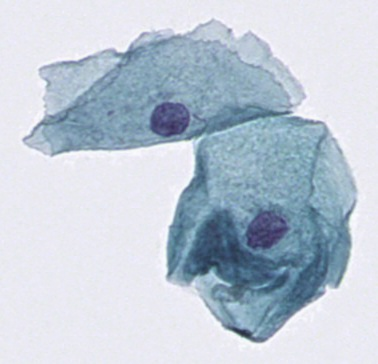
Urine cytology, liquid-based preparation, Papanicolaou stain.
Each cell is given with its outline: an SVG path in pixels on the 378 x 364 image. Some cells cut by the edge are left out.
- d="M305 92L289 69L274 58L270 44L254 31L237 40L224 23L207 22L184 36L180 30L171 33H147L139 37L125 53L114 48L74 62L49 66L40 73L48 87L45 90L43 120L34 133L23 138L22 142L32 151L50 158L76 151L94 153L138 150L164 142L198 139L251 122L259 124L274 117L292 114L304 102Z": superficial squamous epithelial cell
- d="M223 107L212 112L196 133L193 178L185 188L167 240V283L178 287L190 286L214 320L234 337L251 344H266L300 310L320 298L329 287L341 284L352 250L351 219L357 203V187L351 167L337 147L333 131L326 122L298 118L254 105L243 108Z": superficial squamous epithelial cell
In this view: 2 superficial squamous cells.